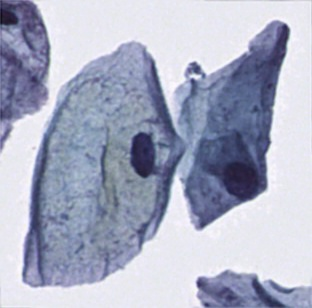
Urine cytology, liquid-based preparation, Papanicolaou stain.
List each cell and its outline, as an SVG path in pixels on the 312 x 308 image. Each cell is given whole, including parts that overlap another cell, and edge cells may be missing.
Superficial squamous cell at d="M284 22L270 23L253 38L247 53L214 74L182 82L172 96L177 109L178 134L184 146L190 150V160L181 168L180 176L190 221L197 230L206 228L230 208L257 198L268 186L266 156L270 147L278 78L290 30Z"
Superficial squamous cell at d="M138 42H125L113 53L94 59L70 82H66L58 94L56 108L44 130L42 144L38 149L32 178L30 228L24 241L22 280L30 286H77L102 281L139 254L145 242L155 235L166 214L174 175L184 159L186 146L174 130L152 56Z"
Cells identified: 2 superficial squamous cells.